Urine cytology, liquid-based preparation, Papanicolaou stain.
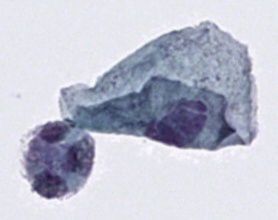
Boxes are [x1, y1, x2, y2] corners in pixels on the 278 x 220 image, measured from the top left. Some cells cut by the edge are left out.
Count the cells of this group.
Cells identified: 1 superficial squamous cell and 1 urothelial cell.
1. Superficial squamous epithelial cell: [59, 22, 259, 150]
2. Urothelial cell: [21, 120, 95, 200]